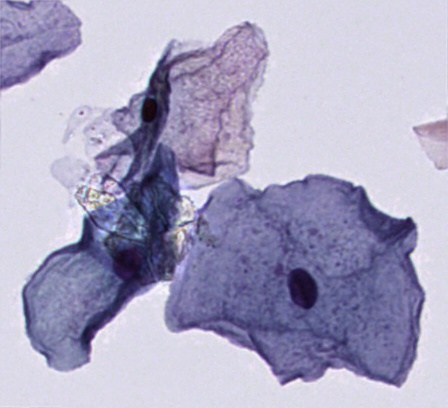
ThinPrep urine specimen, Pap stain; focal planes merged into one sharp picture.
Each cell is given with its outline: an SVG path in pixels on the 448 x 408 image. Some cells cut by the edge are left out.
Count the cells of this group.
2 superficial squamous cells.
1. Superficial squamous epithelial cell: d="M216 187L190 228L184 262L172 280L170 294L164 306V323L172 332L208 330L238 347L253 350L266 360L283 384L296 380L314 382L320 380L327 370L348 368L362 377L402 386L416 360L420 338V315L426 300V294L410 261V254L418 240L414 221L410 218H392L382 214L374 208L362 187L323 174H312L288 184H272L263 190H257L243 180H230Z"
2. Superficial squamous epithelial cell: d="M146 200L125 195L92 204L82 218V228L77 239L46 255L31 270L21 291V308L32 348L52 369L63 374L84 370L90 365L99 329L112 315L126 306L163 293L173 283L180 257V236L169 219Z"